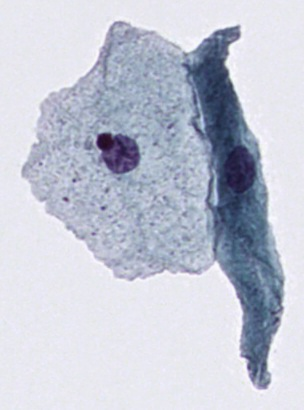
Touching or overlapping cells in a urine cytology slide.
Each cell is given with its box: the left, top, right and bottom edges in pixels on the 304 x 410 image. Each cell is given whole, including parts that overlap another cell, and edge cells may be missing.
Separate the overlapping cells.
In this view: 2 superficial squamous cells.
Superficial squamous cell at left=22, top=21, right=240, bottom=281
Superficial squamous cell at left=188, top=27, right=285, bottom=389